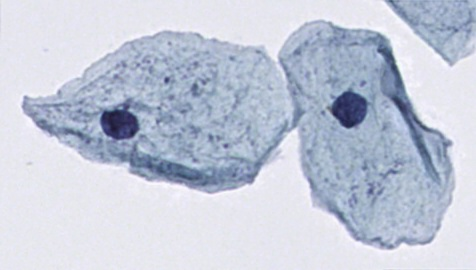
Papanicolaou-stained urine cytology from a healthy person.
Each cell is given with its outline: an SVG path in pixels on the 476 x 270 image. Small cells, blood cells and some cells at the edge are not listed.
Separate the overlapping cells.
Cells identified: 2 superficial squamous cells.
- d="M22 99V110L38 127L89 161L126 165L142 179L178 183L205 193H221L253 182L259 170L279 155L285 136L298 125L300 106L294 92L270 53L258 45H236L218 39H207L192 31H160L155 35L133 39L112 54L92 63L78 79L71 80L54 95L39 99Z": superficial squamous epithelial cell
- d="M300 27L281 47L278 63L286 79L294 112L300 167L310 185V197L314 207L337 218L352 239L377 249L392 251L401 245L430 243L440 229L456 184L450 161V139L438 130L424 125L413 109L398 71L392 46L384 35L370 29H343L328 21H311Z": superficial squamous epithelial cell